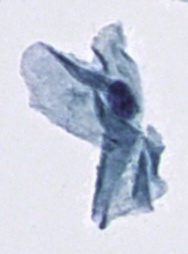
ThinPrep urine specimen, Pap stain; focal planes merged into one sharp picture.
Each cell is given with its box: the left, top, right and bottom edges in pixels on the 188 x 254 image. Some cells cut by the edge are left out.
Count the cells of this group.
Cells identified: 2 superficial squamous cells.
- left=20, top=23, right=144, bottom=149: superficial squamous cell
- left=90, top=104, right=170, bottom=233: superficial squamous cell